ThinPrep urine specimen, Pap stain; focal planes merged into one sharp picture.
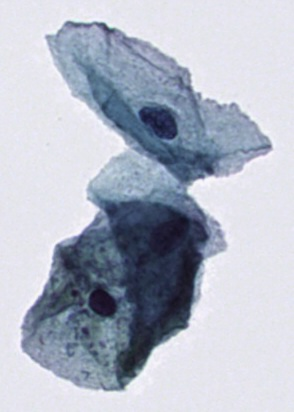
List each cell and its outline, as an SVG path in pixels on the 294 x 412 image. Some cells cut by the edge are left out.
- d="M47 39L56 67L76 97L113 128L129 147L159 162L184 186H191L193 182L203 178L232 176L247 162L268 154L273 148L271 141L239 106L221 104L199 96L184 67L145 40L131 38L103 22H67Z": superficial squamous epithelial cell
- d="M86 188L87 198L101 208L115 241L133 272L158 270L174 264L186 265L195 260L203 262L227 249V240L218 221L206 213L187 192L188 186L194 182V176L184 168L172 167L151 152L135 148L120 152L104 165Z": superficial squamous epithelial cell
- d="M159 204L121 200L107 206L81 235L58 243L53 250L49 279L37 302L25 314L21 325V346L29 358L59 378H65L75 385L91 390L118 392L137 377L159 344L186 328L191 320L192 308L201 296L205 257L174 227L168 210Z": superficial squamous epithelial cell
3 superficial squamous cells.